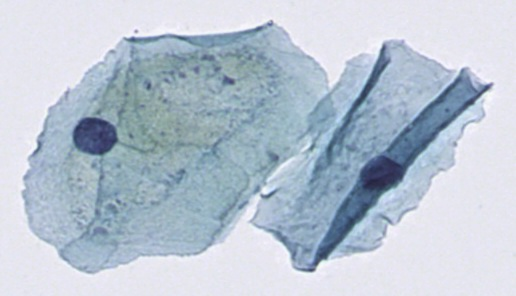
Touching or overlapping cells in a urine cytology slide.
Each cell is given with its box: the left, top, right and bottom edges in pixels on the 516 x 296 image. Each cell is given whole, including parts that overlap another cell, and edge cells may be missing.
1. Superficial squamous cell: left=24, top=22, right=338, bottom=274
2. Superficial squamous cell: left=250, top=41, right=494, bottom=275
2 superficial squamous cells.